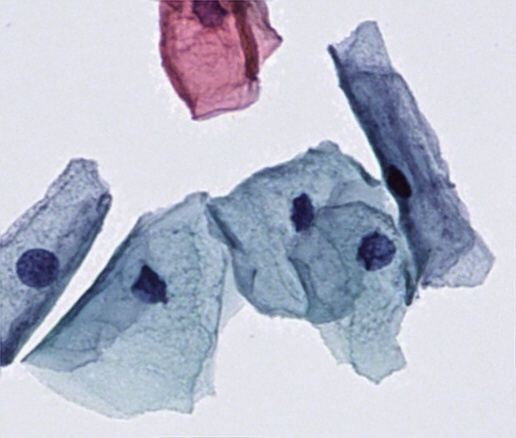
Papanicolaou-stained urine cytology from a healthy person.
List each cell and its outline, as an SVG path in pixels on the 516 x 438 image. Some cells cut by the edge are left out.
1. Superficial squamous cell: d="M365 21L344 40L331 44L328 52L334 62L338 84L379 161L383 182L398 204V227L414 260L418 282L427 289L476 287L483 283L494 266V255L471 226L468 209L450 178V168L443 157L434 129L420 113L404 79L393 69L377 22Z"
2. Superficial squamous cell: d="M334 141H323L286 163L260 169L228 195L212 200L206 209L211 233L230 251L232 274L238 292L268 317L304 319L319 326L345 319L361 297L370 273L409 253L408 243L394 216L390 200L377 179L362 163L342 153Z"
3. Superficial squamous cell: d="M94 159H72L53 181L44 197L24 211L1 236L0 367L12 363L19 348L42 323L74 273L80 269L82 261L102 231L112 207V195Z"
4. Superficial squamous cell: d="M366 193L334 201L316 212L291 234L285 244L284 259L302 289L304 317L319 327L322 339L332 355L371 382L380 383L406 365L399 347L398 335L405 314L420 297L422 263L386 195Z"
5. Superficial squamous cell: d="M217 200L210 198L204 191L190 193L176 205L144 213L129 236L119 244L91 288L28 354L24 362L26 367L51 390L76 404L110 417L131 419L136 415L160 409L192 413L197 400L214 391L216 347L220 330L244 305V299L252 289L254 281L252 265L244 255Z"
5 superficial squamous cells.